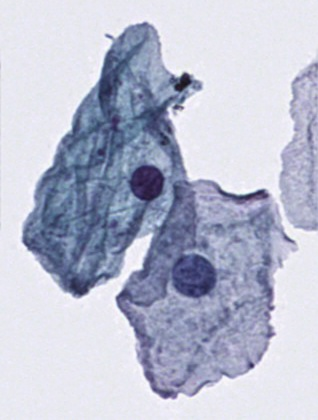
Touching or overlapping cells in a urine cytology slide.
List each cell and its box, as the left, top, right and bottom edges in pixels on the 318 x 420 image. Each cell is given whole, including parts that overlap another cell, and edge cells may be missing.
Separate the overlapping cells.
2 superficial squamous cells.
Superficial squamous cells: left=21, top=22, right=201, bottom=298; left=116, top=180, right=297, bottom=400